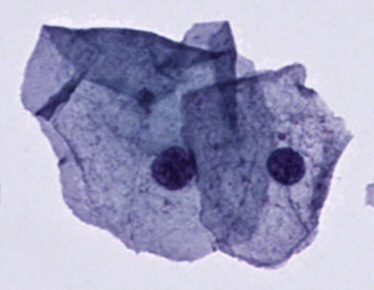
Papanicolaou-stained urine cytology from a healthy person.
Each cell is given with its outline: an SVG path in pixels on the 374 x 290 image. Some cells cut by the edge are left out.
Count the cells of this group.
In this view: 2 superficial squamous cells.
- d="M227 21L198 23L187 31L184 41L180 43L151 31L68 29L47 25L41 28L39 41L30 56L21 87V99L26 110L39 121L42 131L57 153L64 201L81 220L107 229L137 253H154L172 261H197L215 251H223L243 242L259 223L269 190L267 159L271 151L273 120L253 76V65L250 60L238 55Z": superficial squamous epithelial cell
- d="M291 63L275 71L239 75L197 89L185 96L181 103L183 124L179 145L176 149L163 154L159 160V169L164 176L171 174L176 161L180 159L191 169L201 198L199 217L214 237L217 249L229 257L264 269L283 267L290 258L314 242L333 171L351 141V133L345 121L333 114L318 93L305 82L307 71L305 65Z": superficial squamous epithelial cell